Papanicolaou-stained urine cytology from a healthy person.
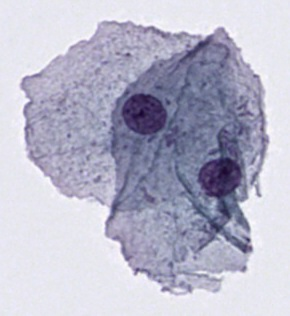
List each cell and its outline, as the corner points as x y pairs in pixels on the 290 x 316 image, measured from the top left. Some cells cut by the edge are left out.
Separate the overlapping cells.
In this view: 2 superficial squamous cells.
- [21 81 21 88 27 95 23 110 27 156 44 171 61 193 71 198 95 200 111 208 132 210 154 201 175 184 182 184 197 192 205 189 214 170 215 145 223 134 229 115 225 90 229 55 226 46 213 38 215 34 209 38 187 32 171 34 151 26 105 20 97 26 93 38 73 44 44 71 25 76]: superficial squamous cell
- [221 28 185 55 160 63 139 79 121 100 111 134 111 152 117 165 119 184 105 224 105 235 118 242 123 258 135 274 145 276 169 293 178 296 187 296 195 290 216 291 221 285 219 276 229 272 243 271 253 252 251 227 241 206 259 190 259 174 269 150 265 92 256 73 242 59 239 48]: superficial squamous cell